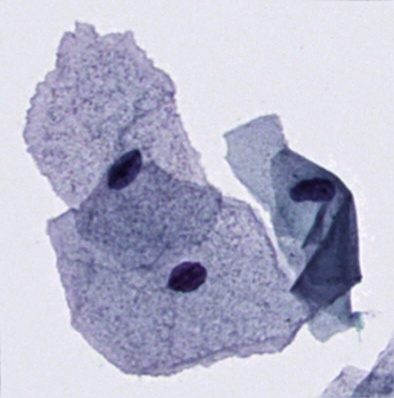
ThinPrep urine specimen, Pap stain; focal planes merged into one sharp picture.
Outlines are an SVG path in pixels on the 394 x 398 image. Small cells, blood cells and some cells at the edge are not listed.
1. Superficial squamous epithelial cell: d="M82 23L67 33L59 43L57 63L40 82L30 103L23 139L30 155L55 193L77 212L85 235L98 248L130 269H146L175 263L190 255L211 229L220 205L221 193L205 180L201 158L191 145L177 113L175 84L170 76L158 70L149 61L129 31L99 37L91 25Z"
2. Superficial squamous epithelial cell: d="M231 129L225 136L227 161L237 181L269 213L282 259L297 276L293 293L313 312L342 316L348 304L350 289L361 280L359 229L352 194L340 178L287 147L281 122L276 116L259 117Z"
3. Superficial squamous epithelial cell: d="M48 223L47 232L55 249L57 269L65 289L72 327L106 360L129 375L170 377L189 367H207L229 357L278 353L291 343L299 329L313 315L311 305L297 295L293 277L282 263L261 215L249 203L235 197L223 196L212 185L179 180L159 167L145 165L123 184L103 186L81 206L52 218Z"
3 superficial squamous cells.